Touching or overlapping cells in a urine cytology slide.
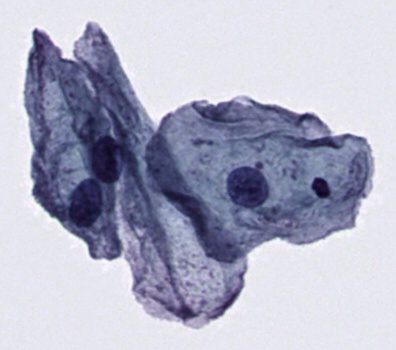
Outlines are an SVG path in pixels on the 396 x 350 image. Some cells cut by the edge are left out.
Superficial squamous epithelial cell at d="M89 19L75 33L69 47L63 89L70 118L86 148L92 174L98 179L132 188L170 185L174 165L165 136L116 57L108 28L98 19Z"
Superficial squamous epithelial cell at d="M36 29L24 86V107L29 115L34 144L32 196L40 207L59 219L66 231L85 240L94 259H116L122 251L120 194L123 185H127L134 197L141 193L144 144L128 139L117 129L111 112L96 91L88 67L77 59L64 58L54 41L42 29Z"
Superficial squamous epithelial cell at d="M144 157L146 175L151 184L185 217L202 251L219 263H236L256 246L272 239L304 245L319 241L331 233L352 229L360 204L371 193L374 184V159L366 139L356 135H331L321 120L312 113L298 115L278 105L258 103L248 97H236L222 103L195 101L182 105L162 119Z"
Superficial squamous epithelial cell at d="M159 135L150 145L139 173L123 182L118 191L122 251L132 269L134 296L148 315L154 319L179 321L187 327L202 329L212 319L221 316L240 294L248 269V259L241 242L189 188L172 147Z"
4 superficial squamous cells.